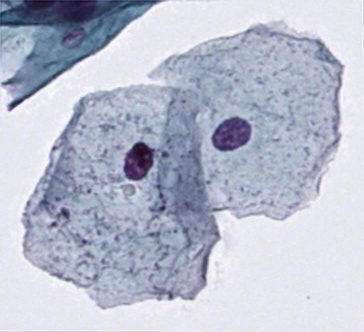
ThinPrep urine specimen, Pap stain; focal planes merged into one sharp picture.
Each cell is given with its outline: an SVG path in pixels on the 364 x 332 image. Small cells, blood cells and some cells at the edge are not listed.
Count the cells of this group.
Cells identified: 2 superficial squamous cells.
- d="M315 32L297 33L282 21L267 25L256 24L237 36L208 39L185 54L175 55L149 74L150 79H165L173 96L159 160L161 202L155 206V212L189 213L227 209L241 219L251 215H262L285 221L316 204L322 179L330 173L343 141L340 132L342 114L338 99L345 67L331 55Z": superficial squamous epithelial cell
- d="M164 86L134 84L82 96L74 107L67 126L53 144L45 172L22 212V250L25 259L60 280L84 288L95 305L102 308H116L146 300H190L205 288L210 252L220 238L218 224L210 207L200 136L194 124L196 103L190 96Z": superficial squamous epithelial cell